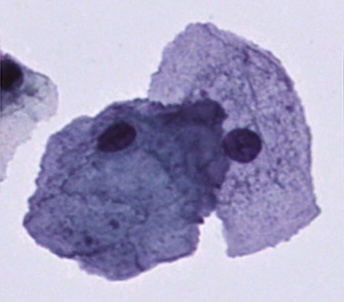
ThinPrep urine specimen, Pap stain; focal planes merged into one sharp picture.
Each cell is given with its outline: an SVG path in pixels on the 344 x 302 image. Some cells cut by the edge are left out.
- d="M190 23L164 47L159 69L150 81L148 97L137 108L140 141L157 160L185 204L199 217L210 213L216 214L222 225L226 253L237 259L287 241L321 213L312 180V132L291 79L282 63L271 52L212 23Z": superficial squamous epithelial cell
- d="M212 104L192 103L166 107L146 99H128L106 106L95 117L82 115L72 119L46 142L36 189L28 200V215L24 218L23 227L39 244L54 254L74 259L91 275L106 277L111 281H128L160 263L190 257L200 243L201 224L216 208L218 193L230 167L224 148L220 111Z": superficial squamous epithelial cell
2 superficial squamous cells.